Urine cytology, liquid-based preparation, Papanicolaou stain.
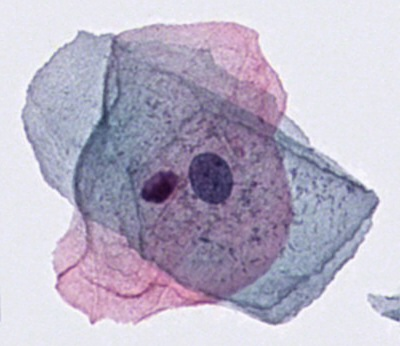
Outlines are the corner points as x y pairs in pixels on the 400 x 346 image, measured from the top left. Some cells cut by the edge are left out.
- [256 30 229 24 202 23 136 29 112 39 109 46 109 68 105 78 105 110 81 155 75 183 75 218 61 236 53 257 56 291 84 316 87 325 143 322 180 309 224 300 270 272 282 255 293 225 289 188 277 150 277 132 286 113 287 99 280 82 267 64 261 48 260 35]: superficial squamous cell
- [77 32 72 41 37 72 23 103 26 138 47 182 63 200 86 210 136 246 151 264 211 301 276 326 291 323 299 318 323 294 339 271 352 263 368 238 380 201 379 194 349 169 316 148 298 127 278 111 275 100 269 93 240 81 219 68 212 51 179 48 155 42 126 41 114 34 89 35]: superficial squamous cell
Cells identified: 2 superficial squamous cells.